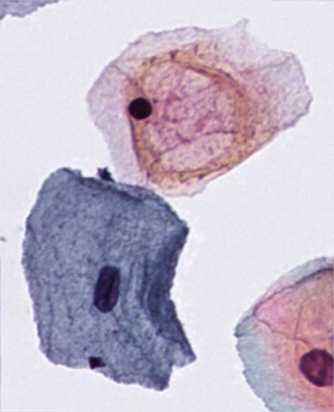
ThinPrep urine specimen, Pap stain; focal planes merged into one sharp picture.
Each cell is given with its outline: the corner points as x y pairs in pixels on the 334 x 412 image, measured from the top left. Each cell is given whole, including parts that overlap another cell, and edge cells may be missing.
Superficial squamous cell at [297 57 291 52 269 48 253 38 248 24 243 20 220 30 185 26 139 36 104 67 87 93 87 109 91 120 101 130 108 145 113 174 125 186 155 192 168 198 181 198 199 193 209 181 239 166 251 154 270 143 278 133 295 126 308 113 313 98]
Superficial squamous cell at [61 168 48 177 39 190 35 206 25 224 21 255 22 268 33 300 33 315 41 352 54 364 95 370 119 384 135 384 163 392 169 384 172 369 189 365 195 359 177 316 175 302 171 298 171 286 179 254 189 229 166 201 147 188 119 184 106 175 84 176 73 168]
Cells identified: 2 superficial squamous cells.